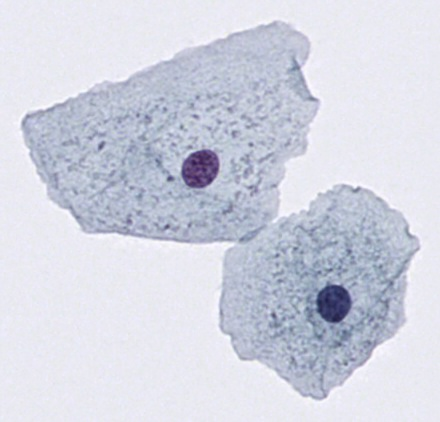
Urine cytology, liquid-based preparation, Papanicolaou stain.
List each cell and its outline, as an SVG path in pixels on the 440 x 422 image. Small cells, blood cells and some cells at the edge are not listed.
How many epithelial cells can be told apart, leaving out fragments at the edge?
2 superficial squamous cells.
1. Superficial squamous epithelial cell: d="M309 41L282 21L260 25L248 31L233 33L214 43L184 49L170 60L147 67L126 81L98 83L78 97L28 113L22 121V137L40 179L46 183L48 197L71 212L86 233H118L128 237L182 243H240L278 215L280 181L284 177L286 162L304 155L307 151L308 129L318 110V103L307 89L302 76V65L310 54Z"
2. Superficial squamous epithelial cell: d="M344 183L334 185L318 195L304 212L278 219L240 240L228 249L222 263V295L218 326L231 339L232 347L239 358L260 361L278 373L300 395L315 401L328 397L329 392L343 384L368 360L374 349L388 341L406 320V271L420 247V240L410 232L401 213L388 207L369 190Z"